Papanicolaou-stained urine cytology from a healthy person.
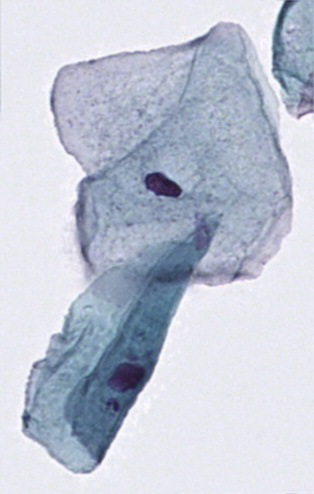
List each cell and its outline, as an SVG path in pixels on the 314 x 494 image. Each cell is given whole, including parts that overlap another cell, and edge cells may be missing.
1. Superficial squamous cell: d="M296 1L285 4L277 16L273 31V75L283 93L288 113L301 119L313 111V13L309 3Z"
2. Superficial squamous cell: d="M236 23H218L201 39L187 44L145 53H117L93 61L73 63L63 67L58 74L51 95L57 131L65 148L81 161L87 174L77 187L73 217L75 245L81 269L90 289L113 300L130 301L154 287L185 289L189 283L223 285L233 281L257 279L290 231L293 222V180L279 141V104L259 65L251 37Z"
3. Superficial squamous cell: d="M188 243L161 247L148 258L113 266L94 278L67 312L63 329L49 339L45 357L31 367L25 388L21 428L27 438L41 443L52 458L69 470L86 475L98 466L135 405L139 393L149 383L161 355L169 323L189 283V269L195 257V249Z"
In this view: 3 superficial squamous cells.